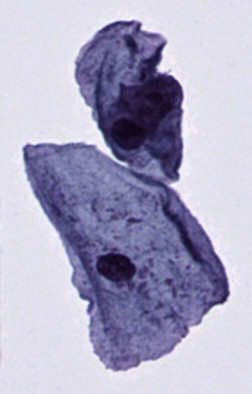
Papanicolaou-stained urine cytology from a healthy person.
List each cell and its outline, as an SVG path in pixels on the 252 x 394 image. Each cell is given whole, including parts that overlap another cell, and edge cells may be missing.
Superficial squamous cell at d="M141 69L91 102L92 114L113 155L128 165L134 175L153 185H170L178 178L184 151V91L173 76Z"
Superficial squamous cell at d="M26 145L22 151L26 177L50 223L60 233L72 265V283L89 305L88 337L92 349L108 368L114 371H127L142 361L162 358L184 339L190 328L204 319L212 307L226 301L230 295V287L224 265L208 235L175 190L124 169L102 151L86 143Z"
Cells identified: 2 superficial squamous cells.